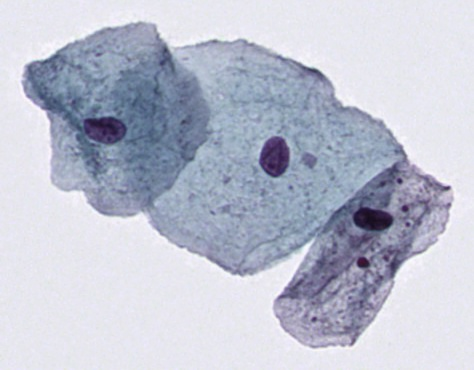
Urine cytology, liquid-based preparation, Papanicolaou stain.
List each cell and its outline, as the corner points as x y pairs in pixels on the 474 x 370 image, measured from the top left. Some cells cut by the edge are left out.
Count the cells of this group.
3 superficial squamous cells.
Superficial squamous epithelial cell at [151 23 133 23 101 29 85 39 65 45 43 61 31 61 21 75 24 93 45 111 51 121 52 184 59 189 80 189 87 195 91 206 103 215 133 217 148 208 173 184 181 169 194 157 209 127 211 112 205 93 194 76 173 61 169 48]
Superficial squamous epithelial cell at [211 39 197 45 171 49 167 61 155 69 134 70 122 78 115 93 115 108 121 123 121 165 143 201 144 212 151 225 163 237 177 246 203 256 223 270 246 277 287 260 333 224 353 218 371 198 387 200 397 187 401 173 409 162 406 152 389 127 365 111 341 105 335 97 330 80 321 71 243 39]
Superficial squamous epithelial cell at [449 185 439 183 405 161 384 170 361 187 331 215 315 235 297 273 273 303 275 317 281 327 299 343 313 349 349 347 355 344 387 301 393 281 402 265 409 257 427 250 443 234 449 222 453 203 453 189]